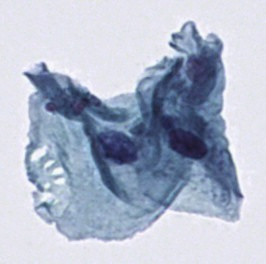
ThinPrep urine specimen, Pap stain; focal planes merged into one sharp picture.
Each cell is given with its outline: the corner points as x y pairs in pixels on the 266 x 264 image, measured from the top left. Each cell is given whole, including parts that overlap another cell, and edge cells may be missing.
Superficial squamous cell at [183 20 173 26 170 32 164 97 174 115 206 137 219 141 225 138 227 83 222 36 212 34 193 20]
Superficial squamous cell at [25 69 25 77 38 102 50 116 90 129 89 125 99 122 107 115 108 105 103 99 75 78 52 73 45 64 30 65]
Superficial squamous cell at [159 60 144 72 138 85 144 112 133 134 131 162 141 191 157 204 238 224 245 194 236 170 230 132 224 117 201 88 187 62 178 56]
Superficial squamous cell at [103 97 91 107 85 118 84 136 106 187 117 198 131 205 162 213 184 176 188 164 188 149 174 114 161 96 148 90 133 90]
Superficial squamous cell at [34 90 28 97 28 137 23 148 23 164 32 180 32 206 35 212 50 222 62 238 73 240 90 237 101 241 126 241 148 229 194 180 198 164 189 138 168 119 145 108 92 102 50 87]
In this view: 5 superficial squamous cells.